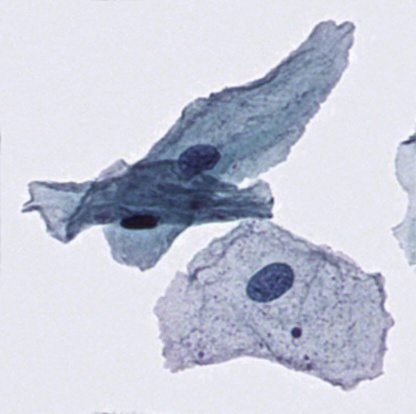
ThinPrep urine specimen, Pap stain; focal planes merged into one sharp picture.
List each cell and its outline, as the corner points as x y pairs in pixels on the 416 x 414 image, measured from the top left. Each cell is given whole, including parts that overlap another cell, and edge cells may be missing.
- [354 25 350 21 323 21 316 25 312 35 291 56 258 81 239 87 228 87 188 103 169 132 142 161 132 167 122 187 124 201 129 205 150 209 172 220 192 225 202 222 211 206 224 193 236 189 245 179 252 179 283 162 290 153 290 147 303 135 308 121 315 116 348 66 348 54 354 41]: superficial squamous cell
- [23 212 38 217 55 239 68 245 86 230 103 224 161 233 200 222 201 225 236 225 265 221 275 213 276 199 267 180 246 188 232 185 209 186 206 184 204 174 195 168 162 160 143 160 112 164 72 180 48 182 40 178 29 178 24 186]: superficial squamous cell
- [238 183 212 180 180 160 132 155 118 158 98 172 93 178 92 196 115 263 144 272 152 268 169 251 177 238 202 212 220 198 232 193]: superficial squamous cell
- [154 306 162 343 162 359 169 371 186 371 194 366 224 363 236 357 262 357 292 370 315 375 345 391 381 375 384 370 386 335 394 325 394 319 384 305 386 281 380 273 363 271 348 255 337 252 328 245 306 241 266 217 246 219 231 232 212 239 200 253 195 254 187 269 172 279 165 294]: superficial squamous cell
4 superficial squamous cells.